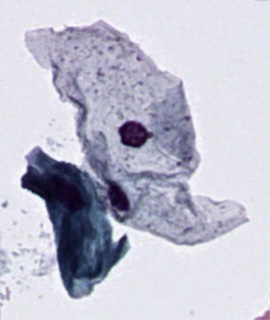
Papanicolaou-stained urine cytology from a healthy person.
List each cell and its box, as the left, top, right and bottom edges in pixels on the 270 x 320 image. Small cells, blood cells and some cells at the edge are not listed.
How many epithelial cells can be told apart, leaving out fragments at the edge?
In this view: 3 superficial squamous cells.
Superficial squamous epithelial cell at left=25, top=20, right=199, bottom=238
Superficial squamous epithelial cell at left=127, top=175, right=252, bottom=246
Superficial squamous epithelial cell at left=20, top=148, right=129, bottom=298